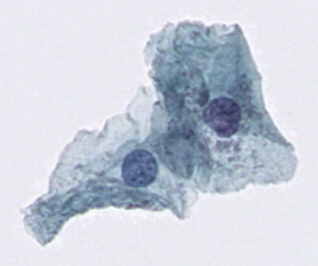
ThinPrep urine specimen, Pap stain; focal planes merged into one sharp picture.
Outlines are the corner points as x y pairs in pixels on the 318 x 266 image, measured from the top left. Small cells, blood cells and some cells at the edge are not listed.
Superficial squamous epithelial cell at [159 29 147 41 143 53 149 66 151 81 159 95 151 119 151 145 162 162 173 173 185 177 203 193 236 193 247 185 275 185 289 181 297 170 295 151 265 110 261 77 240 26 224 23 203 25 198 21 185 21]
Superficial squamous epithelial cell at [200 124 181 107 161 97 156 99 148 89 141 89 125 114 111 118 99 131 82 129 71 139 57 161 50 177 48 191 28 206 23 217 26 229 40 244 47 245 54 240 66 222 91 209 121 207 167 211 178 219 187 218 197 192 204 188 211 171 211 155]
Cells identified: 2 superficial squamous cells.